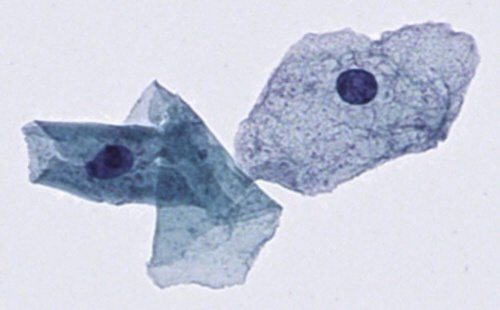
Urine cytology, liquid-based preparation, Papanicolaou stain.
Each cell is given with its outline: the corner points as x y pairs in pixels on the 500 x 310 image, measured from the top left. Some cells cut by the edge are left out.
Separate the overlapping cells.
Cells identified: 2 superficial squamous cells.
Superficial squamous cell at [475 41 468 33 456 32 444 23 408 25 384 33 375 40 350 29 306 34 289 49 268 80 250 115 237 129 232 145 235 163 250 179 277 183 304 195 323 195 334 191 340 183 346 183 394 158 432 150 445 140 462 109 464 94 480 62]
Superficial squamous cell at [22 132 27 147 28 181 34 185 70 194 92 204 107 203 116 207 160 206 172 203 195 205 206 210 211 222 220 224 235 222 240 217 241 210 238 204 223 192 209 172 195 134 185 124 153 128 135 124 115 125 117 123 53 122 31 125]